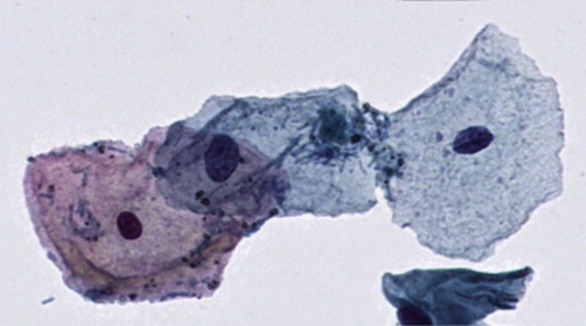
Papanicolaou-stained urine cytology from a healthy person.
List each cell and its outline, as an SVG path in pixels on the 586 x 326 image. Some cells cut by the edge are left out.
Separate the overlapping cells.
In this view: 4 superficial squamous cells.
1. Superficial squamous cell: d="M493 24L486 25L479 31L471 45L441 80L385 118L381 136L373 149L375 181L379 191L387 199L393 223L399 227L413 229L419 243L429 251L447 259L467 263H485L501 239L513 235L541 203L557 199L563 191V166L559 153L565 138L563 110L557 86L551 78L540 73L515 38Z"
2. Superficial squamous cell: d="M385 113L363 105L348 85L293 91L280 97H211L198 114L167 127L164 142L155 149L146 151L145 155L161 195L173 207L195 215L269 219L274 215L335 217L344 213H365L375 204V191L389 158L385 147Z"
3. Superficial squamous cell: d="M285 170L244 139L215 131L191 130L184 123L176 122L161 129L151 128L141 144L126 145L120 140H102L82 147L59 148L33 156L24 174L27 186L26 207L41 246L53 261L61 279L81 297L103 304L159 303L186 298H207L220 284L235 245L241 239L257 233L281 206L290 185Z"
4. Superficial squamous cell: d="M381 288L384 296L397 311V321L402 325L473 326L485 322L499 311H510L518 306L533 280V269L524 267L515 271L491 273L451 267L409 271L400 275L385 273Z"